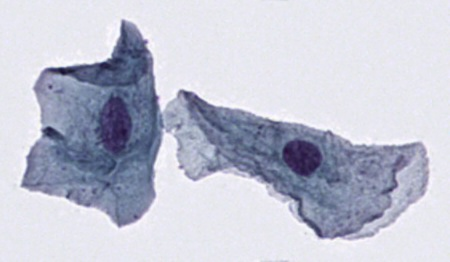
Papanicolaou-stained urine cytology from a healthy person.
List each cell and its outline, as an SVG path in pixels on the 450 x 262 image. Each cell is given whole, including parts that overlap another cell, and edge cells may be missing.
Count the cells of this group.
2 superficial squamous cells.
Superficial squamous epithelial cell at d="M129 21L122 22L115 49L107 62L97 65L47 67L39 73L33 89L39 101L41 135L29 152L27 171L22 179L23 189L65 197L84 207H96L120 227H127L142 218L155 199V159L163 137L152 55L139 29Z"
Superficial squamous epithelial cell at d="M161 118L164 129L177 142V158L188 178L199 181L218 171L253 177L263 183L275 199L287 202L295 219L325 239H369L396 222L413 203L421 199L429 184V157L427 149L421 143L355 145L329 131L298 123L273 121L245 111L209 105L190 91H179L165 107Z"